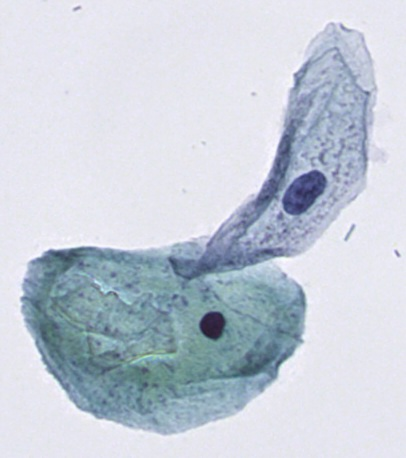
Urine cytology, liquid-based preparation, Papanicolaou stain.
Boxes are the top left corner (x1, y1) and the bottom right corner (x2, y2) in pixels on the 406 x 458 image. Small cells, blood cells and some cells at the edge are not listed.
1. Superficial squamous epithelial cell: x1=171, y1=23, x2=376, y2=276
2. Superficial squamous epithelial cell: x1=19, y1=234, x2=307, y2=436
In this view: 2 superficial squamous cells.